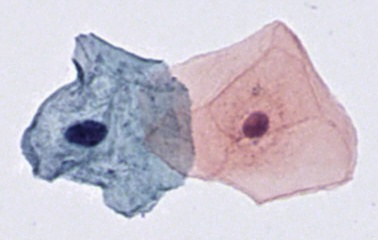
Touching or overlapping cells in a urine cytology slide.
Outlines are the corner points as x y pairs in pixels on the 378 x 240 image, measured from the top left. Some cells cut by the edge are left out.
1. Superficial squamous cell: [279 20 269 22 233 46 193 56 173 66 165 78 150 86 137 100 137 113 146 149 183 176 226 184 249 196 255 204 268 204 273 200 335 190 349 184 357 168 357 132 349 114 329 91 295 32]
2. Superficial squamous cell: [83 32 77 36 73 51 77 78 56 90 39 107 21 137 21 151 39 180 48 182 64 178 81 184 93 184 100 187 104 201 112 211 127 218 136 218 153 210 167 190 183 184 190 174 195 154 191 97 186 87 173 78 165 62 135 56 97 34]
Cells identified: 2 superficial squamous cells.